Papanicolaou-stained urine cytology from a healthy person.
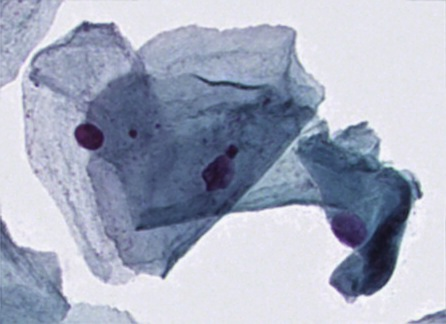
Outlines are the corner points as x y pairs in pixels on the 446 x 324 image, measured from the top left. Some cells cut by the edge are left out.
1. Superficial squamous epithelial cell: [293 28 269 24 229 30 181 26 162 32 145 43 135 54 132 65 108 81 90 100 80 137 89 150 87 170 99 213 122 255 128 255 133 241 138 236 203 216 239 212 243 200 286 155 289 146 306 125 314 120 315 112 325 98 325 89 303 70 295 52 297 33]
2. Superficial squamous epithelial cell: [102 19 81 22 46 46 28 64 20 82 20 132 32 172 65 222 78 250 97 277 108 284 117 285 131 277 135 280 141 276 164 242 168 232 170 202 184 148 180 134 163 105 134 41 120 22]
3. Superficial squamous epithelial cell: [309 140 301 146 301 153 321 187 327 222 339 241 350 248 356 248 357 251 337 266 329 278 329 284 347 302 354 303 363 296 378 292 390 280 396 268 409 214 421 196 421 185 413 173 395 170 391 166 379 166 369 172 351 172 342 166 339 156 326 143]
In this view: 3 superficial squamous cells.